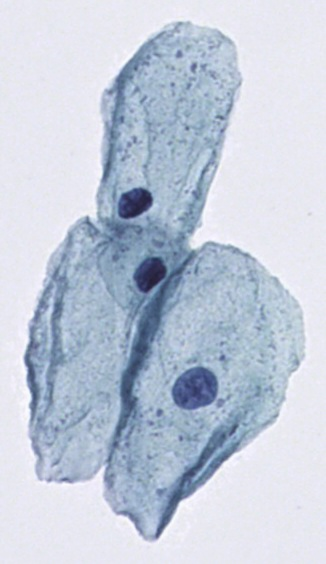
ThinPrep urine specimen, Pap stain; focal planes merged into one sharp picture.
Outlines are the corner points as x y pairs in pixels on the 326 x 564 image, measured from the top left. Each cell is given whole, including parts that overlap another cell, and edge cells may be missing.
- [184 21 167 24 162 31 148 39 123 66 101 98 101 116 104 124 101 142 103 172 95 197 97 226 102 236 99 266 103 278 116 294 123 285 130 283 146 298 147 306 156 313 171 297 177 281 191 262 193 252 189 241 198 228 209 186 219 167 229 120 241 88 235 45 218 30]: superficial squamous cell
- [157 222 97 222 92 218 81 218 74 223 62 244 51 254 43 291 29 322 29 343 23 356 31 392 29 436 35 454 35 472 37 478 43 482 74 484 98 475 100 469 113 458 136 419 135 383 149 358 163 316 178 295 183 276 193 258 187 238]: superficial squamous cell
- [235 246 219 242 200 245 186 263 143 302 137 314 131 356 121 384 121 416 103 472 103 493 111 510 130 519 142 538 148 542 155 542 163 534 178 503 202 487 227 458 275 422 284 402 287 382 305 357 305 329 299 303 275 276]: superficial squamous cell
Cells identified: 3 superficial squamous cells.